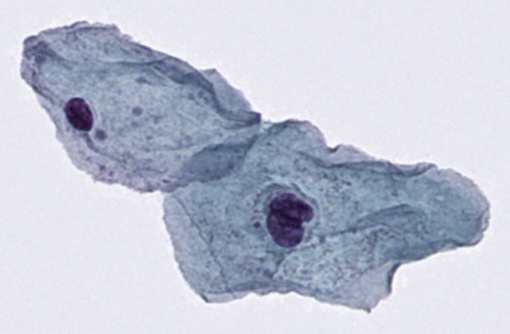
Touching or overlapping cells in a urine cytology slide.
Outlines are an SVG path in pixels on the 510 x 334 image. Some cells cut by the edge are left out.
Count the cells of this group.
In this view: 2 superficial squamous cells.
1. Superficial squamous cell: d="M26 38L21 59L22 78L51 117L59 141L75 165L101 183L126 186L138 193H170L192 181L221 179L235 169L257 136L261 118L251 109L249 101L242 93L229 85L218 70L195 69L177 57L139 45L111 23L77 21L73 25L45 30Z"
2. Superficial squamous cell: d="M163 196V223L170 233L173 257L189 287L205 302L228 303L252 293H299L319 299L323 303L361 311H373L378 303L390 296L393 291V274L401 263L419 261L441 251L477 244L489 226L491 212L489 200L473 181L457 171L443 169L431 163L396 165L391 161L373 159L350 145L328 147L316 126L301 119H285L239 133L222 145L206 148L185 163L176 183Z"